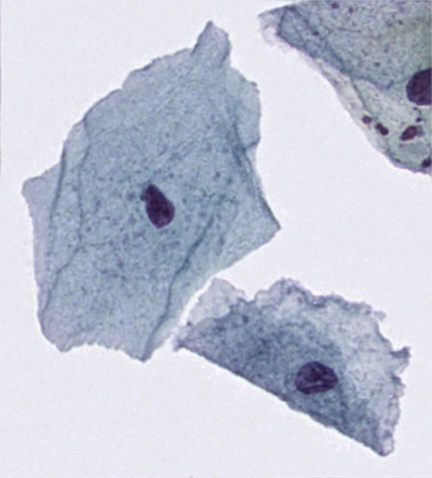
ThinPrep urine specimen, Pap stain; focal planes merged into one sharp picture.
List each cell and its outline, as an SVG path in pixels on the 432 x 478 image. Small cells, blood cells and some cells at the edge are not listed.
1. Superficial squamous epithelial cell: d="M259 16L263 37L270 43L286 45L301 54L302 59L332 85L352 121L361 128L376 151L398 168L418 173L429 171L430 2L300 1L288 3Z"
2. Superficial squamous epithelial cell: d="M215 23L206 25L193 48L158 57L143 68L132 71L120 89L100 99L70 129L59 162L43 174L26 180L22 185V197L28 205L34 224V275L38 289V321L46 339L62 351L81 345H98L122 351L136 361H148L178 325L189 298L212 275L234 265L270 241L280 228L278 219L270 211L264 198L262 184L254 168V154L260 139V93L252 81L242 76L230 64L228 35Z"
3. Superficial squamous epithelial cell: d="M211 282L194 303L187 321L176 331L172 341L173 348L196 353L212 364L224 367L234 375L276 395L292 410L305 414L324 427L344 433L384 457L393 452L394 429L400 417V399L406 391L402 373L410 363V352L407 349L393 348L380 333V311L360 301H349L334 293L314 295L292 279H280L252 299L246 298L224 280Z"
Cells identified: 3 superficial squamous cells.